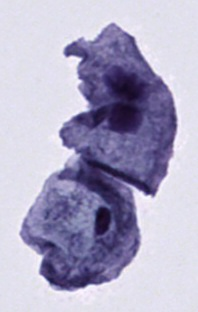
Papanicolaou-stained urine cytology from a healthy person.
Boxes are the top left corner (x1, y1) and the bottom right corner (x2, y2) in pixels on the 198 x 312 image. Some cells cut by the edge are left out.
Superficial squamous cells: x1=65, y1=24, x2=175, y2=122; x1=59, y1=80, x2=177, y2=196; x1=19, y1=154, x2=141, y2=290
3 superficial squamous cells.